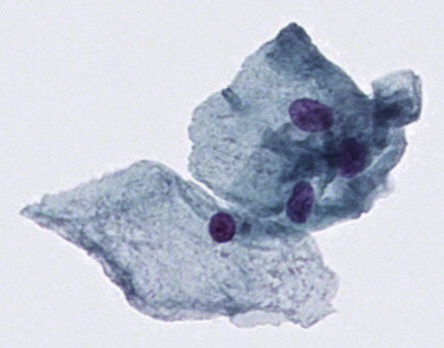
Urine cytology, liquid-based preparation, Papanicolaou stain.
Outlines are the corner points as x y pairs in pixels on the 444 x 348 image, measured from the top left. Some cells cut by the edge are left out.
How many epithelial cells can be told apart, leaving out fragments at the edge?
In this view: 3 superficial squamous cells.
- [298 25 290 25 275 39 252 50 236 80 223 90 202 100 188 125 189 135 193 138 188 163 190 177 210 188 217 198 252 210 260 216 316 205 324 194 329 177 334 172 361 169 384 154 390 146 388 106 383 101 372 100 363 93 339 64 323 56 315 46 316 43]: superficial squamous cell
- [414 69 406 69 383 76 377 80 370 96 347 95 332 105 304 112 277 125 245 161 227 195 226 214 231 229 247 238 278 244 297 244 311 233 346 224 369 210 374 200 392 190 392 167 405 149 404 125 416 119 421 111 421 78]: superficial squamous cell
- [22 212 25 218 54 231 99 261 105 275 121 287 130 305 156 320 181 322 225 316 241 328 286 323 312 328 334 310 334 299 340 280 327 267 318 246 310 236 294 230 283 220 264 216 245 206 222 206 203 187 154 160 138 160 124 170 110 172 66 192 44 196 40 202 28 206]: superficial squamous cell